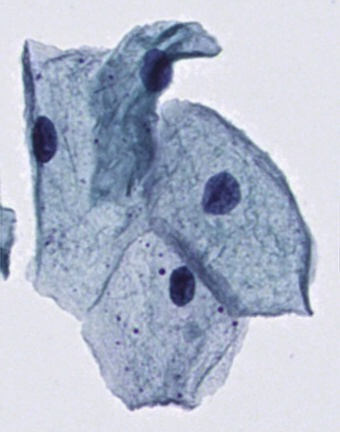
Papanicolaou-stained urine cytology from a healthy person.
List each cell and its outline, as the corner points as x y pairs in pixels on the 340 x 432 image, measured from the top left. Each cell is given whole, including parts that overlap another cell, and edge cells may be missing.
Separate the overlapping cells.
4 superficial squamous cells.
- [200 24 178 21 140 26 117 45 100 70 92 87 90 109 96 166 89 191 91 204 100 204 106 200 122 202 134 192 154 164 158 154 157 105 161 97 170 90 174 65 190 59 214 58 220 55 220 45 209 37]: superficial squamous cell
- [24 41 21 69 26 92 24 126 35 180 37 225 34 231 36 253 26 268 26 279 36 291 52 298 81 322 93 311 99 294 127 248 157 229 160 218 157 177 160 138 159 91 143 82 117 49 114 51 66 48 46 41]: superficial squamous cell
- [163 103 160 144 146 181 152 230 188 261 190 269 222 303 228 315 314 316 309 292 319 271 318 246 308 222 297 210 296 198 286 175 251 136 219 113 204 106 181 101]: superficial squamous cell
- [147 198 144 228 131 240 105 280 102 292 84 318 82 337 96 358 103 380 111 392 130 409 140 410 149 406 174 404 186 410 194 410 206 396 214 394 226 382 232 361 241 349 248 331 248 314 234 294 227 277 210 266 195 245 155 220]: superficial squamous cell